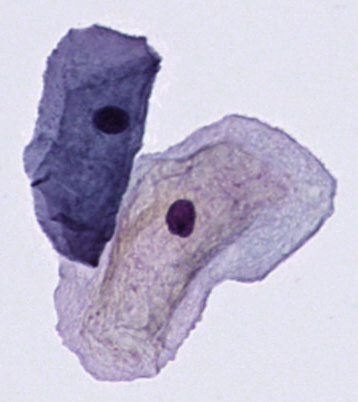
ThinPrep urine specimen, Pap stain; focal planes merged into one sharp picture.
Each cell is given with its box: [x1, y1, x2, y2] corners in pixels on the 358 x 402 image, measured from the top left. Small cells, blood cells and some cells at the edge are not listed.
1. Superficial squamous cell: [21, 27, 161, 267]
2. Superficial squamous cell: [55, 115, 336, 383]
2 superficial squamous cells.